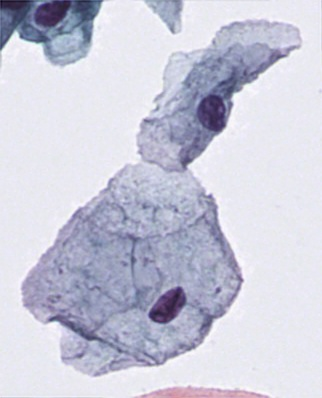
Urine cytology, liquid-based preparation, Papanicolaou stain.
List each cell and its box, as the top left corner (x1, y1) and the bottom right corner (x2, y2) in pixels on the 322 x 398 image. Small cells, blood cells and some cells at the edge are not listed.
Superficial squamous cells: x1=17, y1=1, x2=101, y2=67; x1=137, y1=19, x2=301, y2=171; x1=21, y1=163, x2=243, y2=377
3 superficial squamous cells.